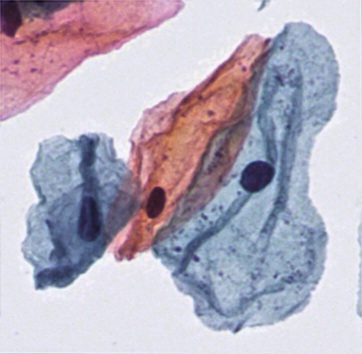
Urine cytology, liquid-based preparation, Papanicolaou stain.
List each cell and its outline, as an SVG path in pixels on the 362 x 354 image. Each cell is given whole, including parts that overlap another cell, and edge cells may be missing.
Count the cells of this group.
Cells identified: 3 superficial squamous cells.
1. Superficial squamous cell: d="M277 40L255 33L247 34L234 53L203 82L188 92L161 100L138 121L128 139L125 171L107 220L108 244L114 260L121 261L180 238L197 211L205 203L206 206L235 166L252 129L264 78Z"
2. Superficial squamous cell: d="M304 22H287L252 59L241 92L192 172L176 209L167 217L153 239L152 252L155 260L171 277L175 288L182 295L192 298L198 316L206 328L215 332L245 335L273 320L293 315L301 304L310 306L325 268L328 230L318 208L307 196L306 177L309 154L316 136L327 124L338 101L339 69L337 57L327 37L321 36L314 27Z"
3. Superficial squamous cell: d="M104 133L91 131L82 134L75 141L55 135L45 139L37 151L31 169V181L39 199L27 211V233L21 252L35 267L33 281L39 289L65 287L76 280L104 254L119 231L138 211L141 202L139 180L128 165L119 159L114 144Z"